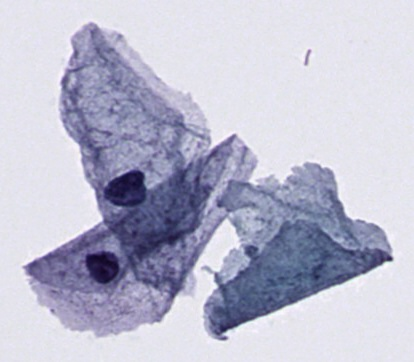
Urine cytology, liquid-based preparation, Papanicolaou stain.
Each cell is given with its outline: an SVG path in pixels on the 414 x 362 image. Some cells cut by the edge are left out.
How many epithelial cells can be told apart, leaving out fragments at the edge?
Cells identified: 3 superficial squamous cells.
Superficial squamous cell at d="M89 23L78 30L71 39L73 53L61 80L59 114L65 129L81 147L83 175L97 193L98 207L105 223L116 233L129 259L139 261L161 246L189 235L201 223L217 189V177L211 160V132L203 111L189 95L174 91L160 82L122 35Z"
Superficial squamous cell at d="M243 139L230 135L213 149L211 160L217 177V189L195 231L161 246L139 261H132L116 233L102 217L26 265L24 280L31 292L68 330L90 336L111 338L153 324L164 317L181 294L186 277L200 252L227 218L215 203L217 193L234 181L249 183L257 166L255 154Z"
Superficial squamous cell at d="M332 170L316 163H305L282 183L275 179H263L259 183L234 181L217 193L215 203L229 217L239 237V244L227 255L215 273V291L205 300V331L212 338L224 339L233 327L275 312L328 287L341 285L392 259L393 251L381 229L372 223L349 219L346 216Z"